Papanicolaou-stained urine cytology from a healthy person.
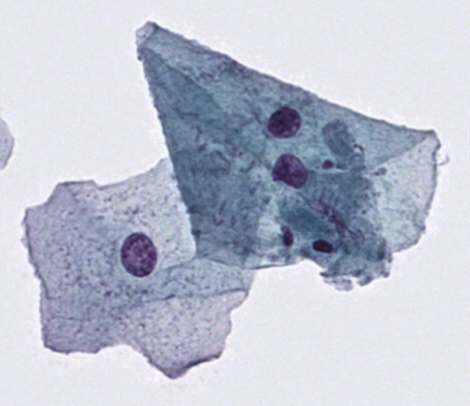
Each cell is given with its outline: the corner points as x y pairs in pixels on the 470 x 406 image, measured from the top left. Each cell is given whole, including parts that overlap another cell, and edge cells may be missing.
- [137 30 134 42 155 122 190 206 203 255 208 261 233 270 257 272 314 260 321 280 339 292 365 291 380 283 401 267 401 263 396 260 419 246 431 219 438 184 441 142 437 132 376 117 329 93 260 71 218 52 190 35 152 22 144 23]: superficial squamous epithelial cell
- [259 181 243 166 225 155 211 151 189 151 117 183 101 185 90 179 59 184 53 189 49 200 25 211 21 241 29 256 29 263 41 284 39 314 43 345 59 353 97 353 105 347 124 344 139 352 152 366 172 379 183 377 190 368 199 363 220 358 233 328 231 313 245 302 255 272 263 266 261 221 265 212 265 191]: superficial squamous epithelial cell
In this view: 2 superficial squamous cells.